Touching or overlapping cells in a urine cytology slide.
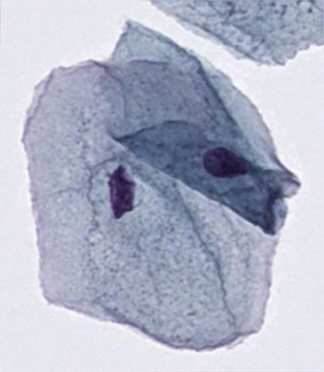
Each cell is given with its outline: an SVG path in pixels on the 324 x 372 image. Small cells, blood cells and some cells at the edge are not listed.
- d="M127 23L111 58L103 66L100 78L104 125L109 134L142 164L194 189L262 232L276 236L286 221V200L300 190V178L279 161L272 136L256 106L229 77L204 57L191 53L165 35L136 22Z": superficial squamous epithelial cell
- d="M54 68L35 89L22 133V142L28 155L30 200L40 253L38 274L45 299L51 304L98 320L130 326L144 336L176 350L207 352L217 348H231L241 343L246 336L258 332L266 316L276 235L284 224L286 205L269 175L220 150L211 138V126L220 121V114L204 80L194 72L165 62L143 60L110 61L104 64L90 60L75 66Z": superficial squamous epithelial cell
2 superficial squamous cells.